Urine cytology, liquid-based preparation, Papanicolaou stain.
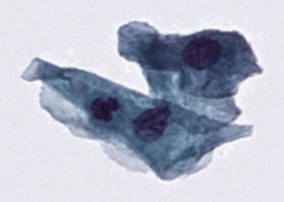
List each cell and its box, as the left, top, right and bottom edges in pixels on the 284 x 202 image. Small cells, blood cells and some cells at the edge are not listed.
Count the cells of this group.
In this view: 2 superficial squamous cells.
- left=117, top=19, right=263, bottom=97: superficial squamous epithelial cell
- left=19, top=58, right=256, bottom=180: superficial squamous epithelial cell